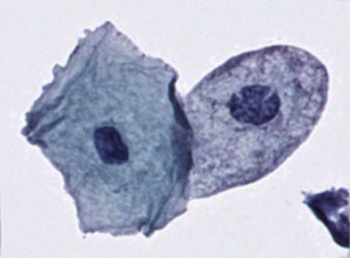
Papanicolaou-stained urine cytology from a healthy person.
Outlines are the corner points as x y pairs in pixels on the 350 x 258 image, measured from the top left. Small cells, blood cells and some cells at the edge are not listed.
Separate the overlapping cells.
In this view: 2 superficial squamous cells.
1. Superficial squamous epithelial cell: [319 59 293 45 271 45 234 56 204 76 184 97 174 94 175 127 170 153 175 180 182 192 191 199 204 199 221 191 251 184 281 165 310 136 324 111 329 89 329 73]
2. Superficial squamous epithelial cell: [105 23 82 38 71 53 67 65 56 70 54 80 44 88 26 115 21 135 39 147 63 174 65 186 77 203 77 218 82 232 109 233 118 237 136 233 150 235 164 228 187 208 187 179 193 163 193 131 183 113 183 101 175 90 176 70 161 59 145 54 116 26]